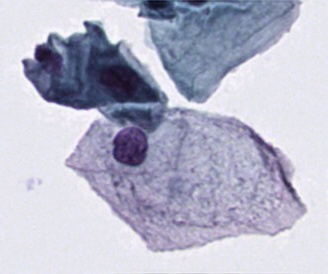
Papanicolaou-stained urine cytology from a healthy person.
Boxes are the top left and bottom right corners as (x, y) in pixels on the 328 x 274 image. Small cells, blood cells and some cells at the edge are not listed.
Superficial squamous cells: (22, 31), (133, 110); (78, 22), (166, 133); (66, 107), (308, 253)
Cells identified: 3 superficial squamous cells.